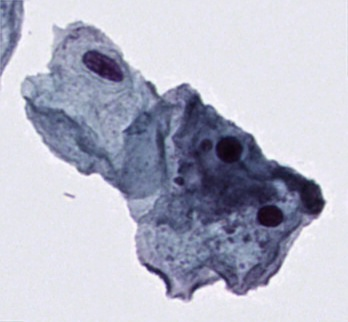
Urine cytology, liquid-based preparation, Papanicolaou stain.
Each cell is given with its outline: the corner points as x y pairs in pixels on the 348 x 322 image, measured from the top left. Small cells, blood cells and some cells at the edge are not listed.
- [58 27 54 33 54 47 47 72 26 78 20 87 28 121 56 157 74 165 82 174 100 174 130 201 151 201 165 191 170 172 170 136 174 125 172 107 154 84 126 63 118 45 100 29 81 21]: superficial squamous epithelial cell
- [188 85 173 88 129 125 123 136 125 152 122 173 126 201 133 222 144 227 162 226 178 235 189 231 195 224 231 216 243 209 273 201 278 196 272 172 255 138 235 122 220 115 214 107 204 107 200 94]: superficial squamous epithelial cell
- [320 185 286 166 270 163 265 159 260 159 254 167 222 167 207 175 191 189 171 191 157 198 149 212 138 221 136 257 145 269 161 278 170 300 186 303 198 289 219 281 235 295 246 295 270 282 283 265 300 233 324 210 326 199]: superficial squamous epithelial cell
3 superficial squamous cells.